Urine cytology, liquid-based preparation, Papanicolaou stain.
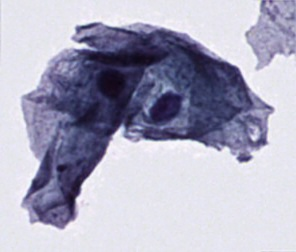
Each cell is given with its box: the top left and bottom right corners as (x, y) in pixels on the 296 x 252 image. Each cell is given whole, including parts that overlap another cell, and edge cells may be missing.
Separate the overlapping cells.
Cells identified: 2 superficial squamous cells.
Superficial squamous cells: (72, 22), (274, 162); (22, 48), (142, 228)